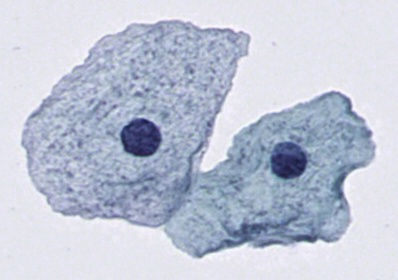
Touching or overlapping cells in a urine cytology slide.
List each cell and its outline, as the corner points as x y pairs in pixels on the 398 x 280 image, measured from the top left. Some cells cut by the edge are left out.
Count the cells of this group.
In this view: 2 superficial squamous cells.
- [249 36 227 28 200 28 185 20 163 20 154 24 132 24 119 34 101 38 85 62 58 81 50 95 25 122 21 140 27 152 27 168 33 186 47 199 49 206 63 216 79 216 87 220 123 218 133 225 159 228 169 222 182 209 193 192 197 169 209 148 217 114 233 86 235 68 249 48]: superficial squamous cell
- [349 98 342 92 325 92 303 104 281 112 271 112 243 129 232 140 229 156 225 162 217 164 213 170 194 172 170 188 165 196 167 216 163 226 169 240 183 253 195 258 204 258 213 252 236 246 266 248 302 242 335 242 341 238 351 224 351 208 345 200 343 182 351 170 367 167 375 158 373 135 366 121 353 111]: superficial squamous cell